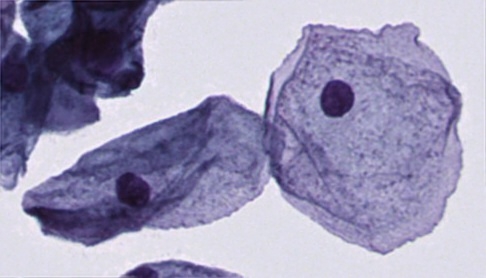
ThinPrep urine specimen, Pap stain; focal planes merged into one sharp picture.
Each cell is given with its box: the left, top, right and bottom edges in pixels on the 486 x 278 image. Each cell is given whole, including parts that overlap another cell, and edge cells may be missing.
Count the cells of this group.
2 superficial squamous cells.
1. Superficial squamous cell: left=259, top=23, right=463, bottom=253
2. Superficial squamous cell: left=21, top=95, right=283, bottom=245